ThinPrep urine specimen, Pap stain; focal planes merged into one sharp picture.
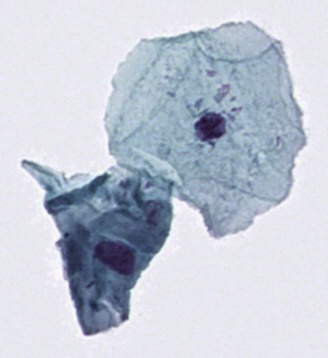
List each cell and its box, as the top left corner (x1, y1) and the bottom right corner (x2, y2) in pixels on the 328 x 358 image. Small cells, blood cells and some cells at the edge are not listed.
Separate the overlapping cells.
In this view: 2 superficial squamous cells.
Superficial squamous cell at x1=104, y1=21, x2=307, y2=237
Superficial squamous cell at x1=21, y1=158, x2=175, y2=335